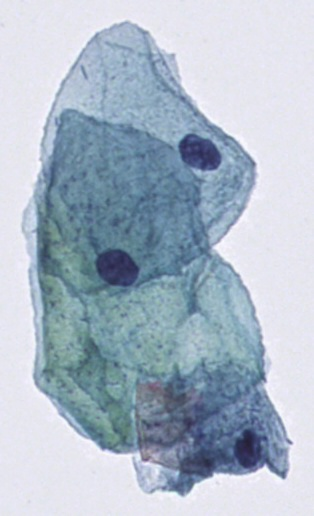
ThinPrep urine specimen, Pap stain; focal planes merged into one sharp picture.
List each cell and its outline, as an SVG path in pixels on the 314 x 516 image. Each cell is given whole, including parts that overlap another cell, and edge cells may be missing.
Superficial squamous cell at d="M129 18L118 19L100 31L78 55L60 85L44 122L37 182L22 204L23 238L33 266L39 273L59 280L66 288L89 296L105 295L115 286L138 285L155 275L180 273L194 258L217 242L238 218L252 193L256 173L249 154L230 137L216 130L188 98L178 76L176 55L159 51L152 44L142 25Z"
Superficial squamous cell at d="M70 112L61 119L55 141L43 160L31 204L23 215V230L33 260L29 270V288L37 338L33 381L79 434L91 438L105 451L131 454L137 450L143 456L155 458L179 442L201 418L230 406L248 391L263 384L269 364L261 327L257 322L251 297L239 274L208 246L197 216L195 178L176 153L153 136H147L132 126L110 124Z"
Superficial squamous cell at d="M265 373L236 362H224L202 368L194 374H176L163 379L144 380L135 396V429L139 443L135 471L141 490L148 494L171 492L187 496L196 483L215 474L241 476L256 472L263 466L275 475L285 477L289 472L291 442L283 420L267 396Z"
In this view: 3 superficial squamous cells.